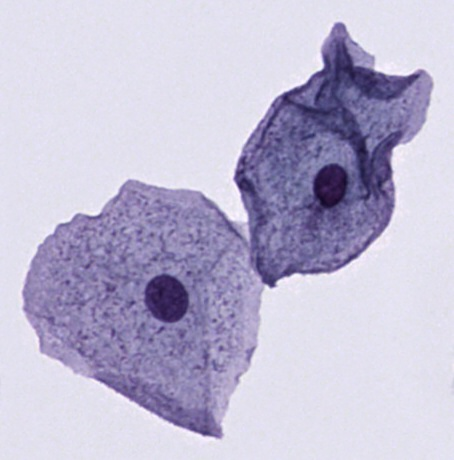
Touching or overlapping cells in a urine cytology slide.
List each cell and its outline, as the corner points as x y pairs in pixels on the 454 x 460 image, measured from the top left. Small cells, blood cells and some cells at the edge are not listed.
- [339 22 321 41 325 53 321 68 268 108 247 137 239 157 234 184 248 214 251 241 269 290 274 291 274 286 281 278 324 276 356 263 373 250 385 235 395 214 395 197 390 182 392 155 401 146 414 145 419 140 433 109 434 81 431 76 416 75 396 79 374 74 370 57 352 38 345 25]: superficial squamous cell
- [129 180 97 216 78 214 57 227 44 241 31 261 23 284 23 310 39 337 39 349 45 356 55 358 83 377 98 380 164 420 198 434 221 438 223 418 229 400 252 361 261 323 259 308 263 282 257 270 249 236 239 222 233 222 215 202 197 190 161 188]: superficial squamous cell
In this view: 2 superficial squamous cells.